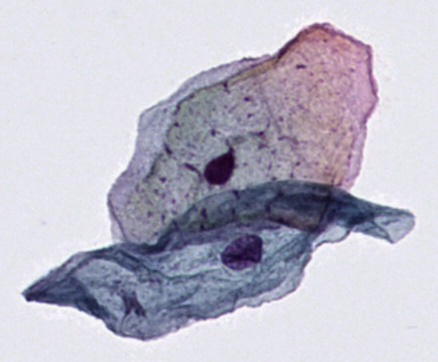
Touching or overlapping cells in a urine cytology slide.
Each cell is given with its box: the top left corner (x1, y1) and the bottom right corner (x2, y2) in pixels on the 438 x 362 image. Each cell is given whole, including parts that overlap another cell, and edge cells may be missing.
Superficial squamous cell at x1=107, y1=23, x2=379, y2=257
Superficial squamous cell at x1=23, y1=179, x2=354, y2=341
In this view: 2 superficial squamous cells.